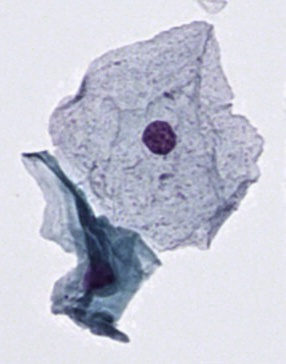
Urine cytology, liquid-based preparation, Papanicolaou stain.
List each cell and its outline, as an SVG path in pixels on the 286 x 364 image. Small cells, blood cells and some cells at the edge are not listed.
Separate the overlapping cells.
2 superficial squamous cells.
Superficial squamous epithelial cell at d="M197 20L168 28L148 40L103 51L88 66L76 92L62 97L56 104L50 132L55 140V157L63 165L73 185L87 195L92 208L101 217H108L114 225L129 226L159 249L206 253L231 215L241 206L247 191L260 178L257 162L265 148V139L247 116L231 112L232 91L221 71L214 28L207 26L204 20Z"
Superficial squamous epithelial cell at d="M22 152L23 163L45 200L40 224L42 238L49 243L62 245L69 255L76 256L75 270L61 277L50 291L51 315H64L82 331L98 338L108 336L115 342L128 344L129 339L116 329L117 323L130 302L161 267L162 261L155 256L139 232L115 227L104 216L98 219L84 191L66 176L58 159L49 151Z"